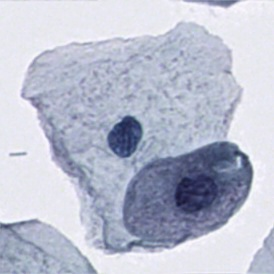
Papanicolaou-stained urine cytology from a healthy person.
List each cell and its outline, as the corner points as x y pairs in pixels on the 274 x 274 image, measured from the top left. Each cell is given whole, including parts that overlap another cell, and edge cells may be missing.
Superficial squamous cell at [193 24 179 24 169 33 158 37 121 37 73 43 60 49 52 48 31 61 23 81 21 98 37 111 37 122 49 146 51 160 72 183 80 204 80 224 92 247 104 254 155 254 173 249 187 241 194 231 206 193 217 180 217 174 211 166 226 150 232 121 241 104 242 90 233 75 229 47]
Superficial squamous cell at [247 155 235 143 220 141 185 155 147 163 127 187 123 203 123 220 127 231 146 251 164 251 187 239 215 231 240 210 248 197 253 169]
In this view: 2 superficial squamous cells.